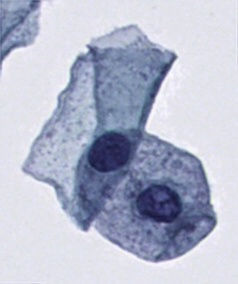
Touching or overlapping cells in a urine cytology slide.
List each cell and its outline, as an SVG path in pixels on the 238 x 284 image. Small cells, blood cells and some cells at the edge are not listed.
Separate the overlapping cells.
In this view: 2 superficial squamous cells.
Superficial squamous epithelial cell at d="M139 26L122 27L90 42L87 50L74 62L69 82L59 92L54 114L41 128L21 168L28 176L53 186L60 204L75 226L82 230L91 228L105 202L127 180L143 140V129L155 96L176 60L173 51L150 42Z"
Superficial squamous epithelial cell at d="M85 152L77 173V196L91 213L94 228L119 248L149 262H168L196 247L216 228L217 214L211 204L208 178L203 164L192 154L144 132L103 133Z"